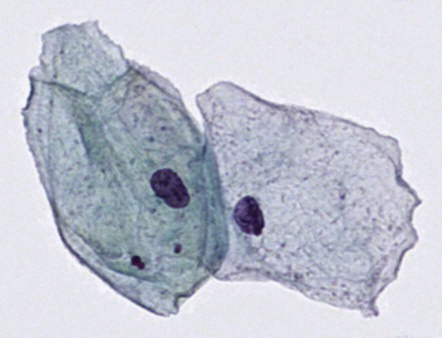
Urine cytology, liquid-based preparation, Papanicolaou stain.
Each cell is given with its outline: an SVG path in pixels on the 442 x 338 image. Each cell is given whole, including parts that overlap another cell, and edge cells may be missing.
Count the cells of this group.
In this view: 2 superficial squamous cells.
1. Superficial squamous epithelial cell: d="M57 27L44 35L41 62L29 73L31 93L23 109V125L39 179L53 209L63 245L78 262L98 274L118 293L153 314L170 317L179 311L183 301L201 289L229 251L227 207L221 189V172L217 157L201 127L188 112L181 93L169 79L129 60L121 47L111 41L93 21Z"
2. Superficial squamous epithelial cell: d="M205 90L195 100L203 117V143L195 163L197 203L201 213V259L211 275L223 281H275L314 301L375 317L376 298L398 277L401 260L419 241V234L411 221L421 201L403 180L401 147L398 141L337 115L265 101L235 83L220 81Z"